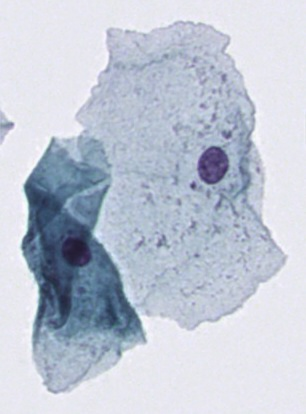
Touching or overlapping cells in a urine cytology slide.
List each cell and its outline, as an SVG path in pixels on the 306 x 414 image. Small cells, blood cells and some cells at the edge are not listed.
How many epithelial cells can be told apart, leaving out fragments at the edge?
2 superficial squamous cells.
Superficial squamous epithelial cell at d="M112 27L107 31L108 64L100 73L87 102L77 112V123L83 131L77 138L79 159L87 171L83 192L92 193L99 198V211L93 230L99 243L111 255L123 290L140 314L145 317H166L173 319L183 329H195L197 325L235 313L257 291L259 284L271 279L287 261L261 217L265 173L258 149L251 139L255 127V107L247 95L243 78L227 51L229 37L221 31L203 23L179 21L147 33Z"
Superficial squamous epithelial cell at d="M89 135H80L77 139L55 138L23 186L29 201V227L21 249L39 285V306L33 324V361L46 387L52 393H67L85 380L107 371L124 352L141 345L145 340L139 315L123 291L121 273L112 257L93 235L101 203L111 184V176L102 148Z"